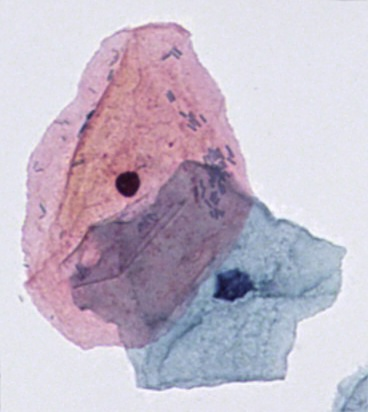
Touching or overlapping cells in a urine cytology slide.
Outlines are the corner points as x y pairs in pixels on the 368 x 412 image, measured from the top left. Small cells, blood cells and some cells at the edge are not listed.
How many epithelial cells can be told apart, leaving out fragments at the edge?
In this view: 2 superficial squamous cells.
- [180 24 150 22 134 28 122 28 104 39 82 74 76 98 46 128 28 160 26 219 22 228 22 250 26 265 24 287 40 314 80 348 91 350 118 344 137 348 149 343 195 295 206 272 235 249 242 228 256 204 256 198 250 190 242 152 228 122 223 94 206 68 200 64 188 30]: superficial squamous cell
- [92 226 88 241 93 246 98 261 93 267 80 266 80 272 71 278 69 289 77 310 90 309 95 317 117 324 118 340 126 352 135 385 150 392 160 393 168 389 192 389 210 385 228 386 241 381 283 381 286 377 287 359 295 342 296 326 335 304 341 292 343 256 346 254 343 246 305 231 297 222 272 219 256 198 238 186 229 172 209 164 185 161 160 187 157 199 134 219 126 222 101 221]: superficial squamous cell